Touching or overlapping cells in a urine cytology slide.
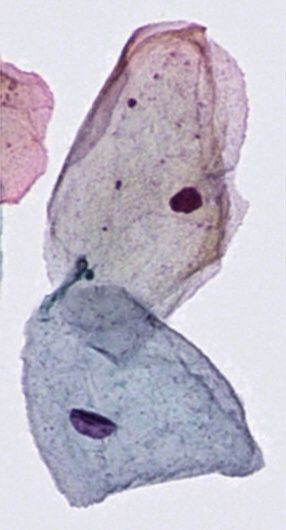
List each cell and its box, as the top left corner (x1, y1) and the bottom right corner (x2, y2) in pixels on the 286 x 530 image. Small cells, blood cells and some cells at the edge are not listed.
1. Superficial squamous epithelial cell: x1=43, y1=21, x2=249, y2=361
2. Superficial squamous epithelial cell: x1=21, y1=275, x2=265, y2=507
In this view: 2 superficial squamous cells.